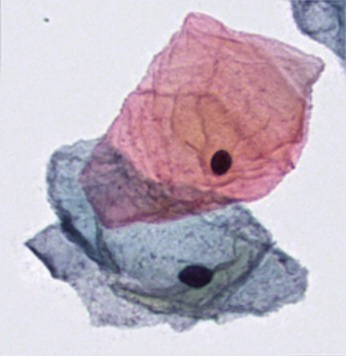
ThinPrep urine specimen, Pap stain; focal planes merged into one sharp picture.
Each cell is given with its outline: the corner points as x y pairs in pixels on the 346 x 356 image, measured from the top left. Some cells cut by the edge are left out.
1. Superficial squamous cell: [325 62 317 56 311 56 275 39 231 30 207 14 191 13 184 19 167 46 151 60 146 74 124 100 121 111 104 138 95 143 91 150 91 156 81 175 81 191 100 226 107 230 120 230 135 222 165 222 186 216 209 214 267 196 297 166 305 150 313 112 311 92 325 68]
2. Superficial squamous cell: [54 151 48 164 48 197 62 222 58 226 29 237 26 245 52 279 65 282 74 289 92 326 151 327 158 321 165 321 169 323 172 331 185 331 193 328 200 320 214 320 218 325 229 325 243 317 263 318 273 315 283 305 299 305 303 301 308 287 306 266 277 249 272 242 272 236 257 221 252 210 240 200 223 192 197 190 192 184 151 180 115 150 107 137 89 141 83 139 77 144 63 144]
In this view: 2 superficial squamous cells.